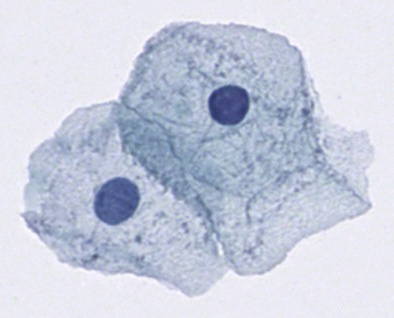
Papanicolaou-stained urine cytology from a healthy person.
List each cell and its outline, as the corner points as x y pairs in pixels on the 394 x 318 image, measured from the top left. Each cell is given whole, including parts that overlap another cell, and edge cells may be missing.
- [143 45 143 51 137 55 133 71 119 96 115 117 119 139 128 154 157 181 212 224 219 245 234 272 239 275 262 275 283 262 294 244 303 237 323 231 345 219 359 217 371 209 367 193 367 167 373 159 370 139 361 131 346 131 319 113 319 101 307 75 305 61 300 51 286 38 263 29 236 23 203 25 194 21 178 21 155 33]: superficial squamous epithelial cell
- [73 112 53 137 36 148 29 159 29 181 23 193 23 216 28 226 58 259 67 265 112 275 133 273 154 278 187 297 199 297 208 292 229 267 223 257 219 241 219 221 225 208 225 191 213 159 198 150 181 131 155 117 119 103 101 103]: superficial squamous epithelial cell
Cells identified: 2 superficial squamous cells.